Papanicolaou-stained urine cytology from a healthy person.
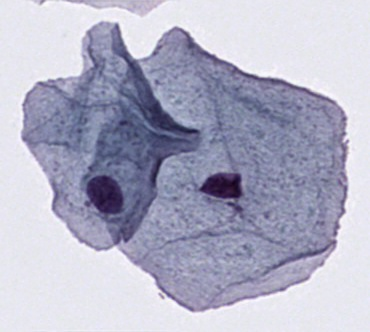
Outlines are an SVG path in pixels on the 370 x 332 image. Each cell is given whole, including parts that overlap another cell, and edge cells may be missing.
Superficial squamous epithelial cell at d="M106 21L91 28L83 38L81 48L85 69L75 78L46 80L32 87L23 101L21 140L41 164L53 188V214L66 223L77 240L97 250H109L134 233L155 196L157 171L164 160L173 154L188 152L201 141V135L196 129L175 122L164 111L138 64L123 44L119 26L115 22Z"
Superficial squamous epithelial cell at d="M176 26L162 35L151 56L136 59L127 69L121 83L119 115L103 126L96 162L90 176L80 188L101 213L119 253L151 277L173 305L200 315L286 291L305 282L324 266L327 255L334 251L338 243L339 227L347 216L348 166L352 145L348 138L347 113L340 104L325 95L278 77L248 74L231 60L214 56L195 41L185 27Z"
Cells identified: 2 superficial squamous cells.